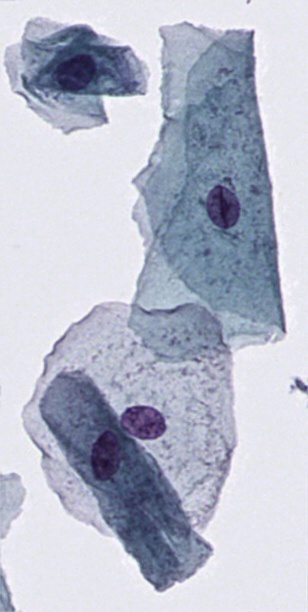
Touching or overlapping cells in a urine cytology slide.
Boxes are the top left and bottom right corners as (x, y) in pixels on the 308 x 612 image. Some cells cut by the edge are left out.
Superficial squamous epithelial cell at (4, 15), (148, 134)
Superficial squamous epithelial cell at (128, 21), (286, 367)
Superficial squamous epithelial cell at (21, 299), (238, 546)
Superficial squamous epithelial cell at (40, 371), (215, 592)
Cells identified: 4 superficial squamous cells.